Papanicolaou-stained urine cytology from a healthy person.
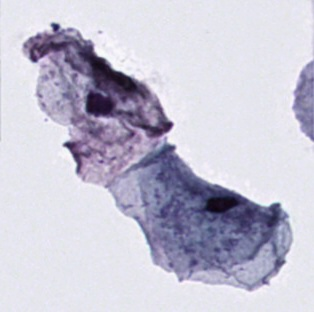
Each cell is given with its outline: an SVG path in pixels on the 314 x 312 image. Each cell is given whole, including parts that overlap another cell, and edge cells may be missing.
- d="M29 38L25 43V54L37 62L39 78L35 86L39 108L45 116L69 128V138L65 145L75 158L76 171L82 181L113 188L147 160L172 129L158 98L143 82L117 72L107 61L98 57L92 43L76 30L65 28L43 32Z": superficial squamous epithelial cell
- d="M110 186L120 211L135 218L145 232L154 263L171 272L181 282L195 280L213 286L258 290L276 277L287 260L293 242V230L286 212L279 204L262 206L239 192L197 178L169 142L157 146L136 167L121 175Z": superficial squamous epithelial cell
In this view: 2 superficial squamous cells.